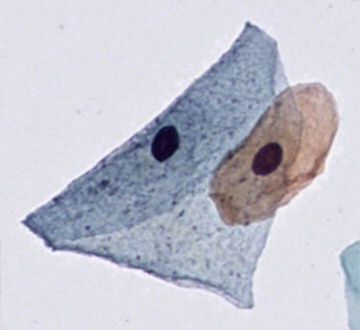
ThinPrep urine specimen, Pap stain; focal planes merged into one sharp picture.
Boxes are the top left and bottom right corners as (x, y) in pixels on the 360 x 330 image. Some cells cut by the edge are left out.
1. Superficial squamous cell: (208, 83), (340, 225)
2. Superficial squamous cell: (24, 23), (336, 270)
Cells identified: 2 superficial squamous cells.